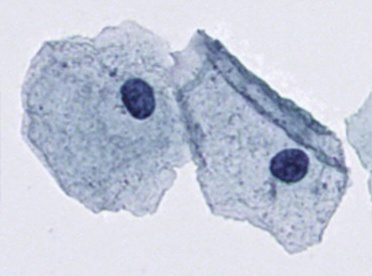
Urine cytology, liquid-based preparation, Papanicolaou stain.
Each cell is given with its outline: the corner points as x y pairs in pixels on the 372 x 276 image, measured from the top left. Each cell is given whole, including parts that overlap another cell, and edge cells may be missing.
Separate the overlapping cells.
2 superficial squamous cells.
1. Superficial squamous cell: [50 40 33 58 20 94 24 110 20 132 25 142 59 187 82 202 88 210 126 210 135 216 150 216 160 206 167 189 176 182 182 166 194 159 200 140 198 127 184 102 186 77 180 68 178 55 172 52 165 39 133 20 108 26 92 38 70 36]
2. Superficial squamous cell: [196 31 189 44 174 59 172 84 180 108 190 160 194 163 196 179 210 210 221 218 242 220 268 231 282 244 283 249 291 254 298 254 318 245 350 186 346 154 340 137 320 124 312 114 280 95 241 65 222 42 204 30]